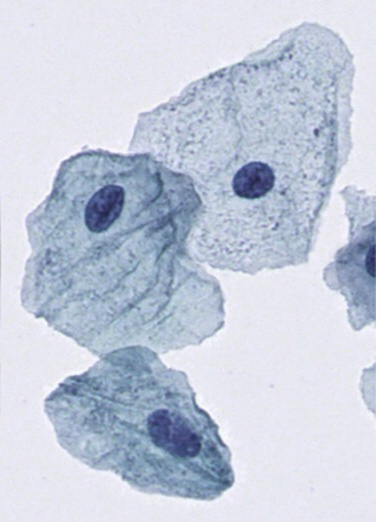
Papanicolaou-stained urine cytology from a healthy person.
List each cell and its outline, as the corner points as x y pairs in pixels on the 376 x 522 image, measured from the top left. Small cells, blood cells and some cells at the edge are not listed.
- [330 29 316 23 305 23 291 29 240 63 224 67 190 83 174 98 139 115 130 143 130 152 146 185 146 212 150 218 166 223 178 235 187 253 200 263 206 263 215 269 259 273 264 269 301 265 310 255 318 237 323 214 328 207 332 185 352 147 350 95 354 80 354 63 339 36]: superficial squamous cell
- [68 157 58 167 49 196 26 219 32 255 25 265 20 291 24 309 41 317 56 331 70 336 101 358 121 363 131 363 141 353 157 355 195 345 219 331 224 325 224 293 218 279 190 253 188 247 189 234 202 214 202 203 188 177 168 168 148 153 112 153 87 148]: superficial squamous cell
- [46 397 44 411 53 423 63 448 76 459 95 469 120 475 125 482 142 493 212 501 230 488 236 479 232 469 232 455 220 437 215 420 197 403 187 375 163 364 148 347 122 347 103 357 82 374 65 379]: superficial squamous cell
In this view: 3 superficial squamous cells.